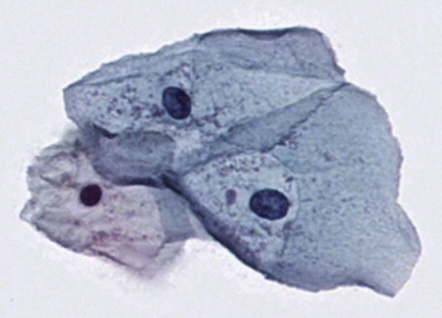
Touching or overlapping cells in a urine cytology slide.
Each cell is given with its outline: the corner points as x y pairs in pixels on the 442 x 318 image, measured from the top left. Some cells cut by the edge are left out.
Superficial squamous epithelial cell at [333 45 325 35 309 27 217 29 197 33 189 39 163 46 153 53 136 53 106 63 69 85 63 93 63 105 66 115 79 129 87 157 103 179 120 187 159 185 165 189 180 191 181 181 185 175 230 155 264 153 285 145 299 129 320 116 336 92 345 85 343 71 337 63]
Superficial squamous epithelial cell at [69 128 59 143 42 150 27 171 27 187 31 196 21 211 22 220 31 223 37 231 55 243 112 263 138 281 163 283 182 261 186 241 197 236 200 231 197 211 184 186 183 175 175 165 175 148 170 139 158 131 145 129 107 133 92 125]
Superficial squamous epithelial cell at [421 255 421 241 417 231 397 201 403 155 391 129 389 115 370 92 351 83 321 89 265 117 235 123 210 142 202 153 176 161 157 180 163 190 161 218 170 236 175 239 190 235 212 238 269 280 305 291 366 287 384 297 395 297 411 277]
Cells identified: 3 superficial squamous cells.